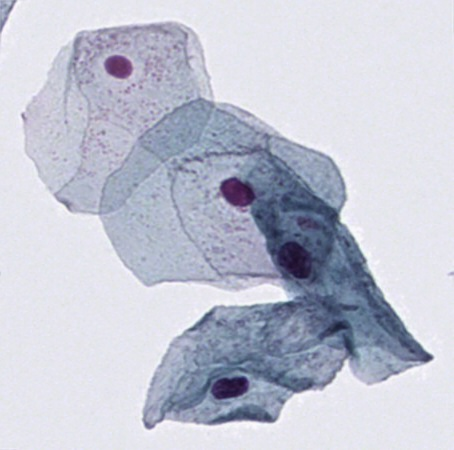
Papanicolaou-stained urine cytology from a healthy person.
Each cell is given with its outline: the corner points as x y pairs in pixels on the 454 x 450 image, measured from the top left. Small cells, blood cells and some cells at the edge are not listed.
Superficial squamous cell at [189 27 175 21 165 21 149 25 119 25 95 31 79 31 72 43 55 57 43 88 31 99 23 112 25 150 36 164 39 176 53 197 68 210 107 215 117 210 161 165 191 150 200 141 213 116 215 105 201 41]
Superficial squamous cell at [107 174 100 194 101 225 114 252 126 262 142 287 150 287 160 282 195 281 204 282 215 290 253 287 259 283 294 289 310 288 323 271 325 258 331 249 336 221 343 211 348 195 347 184 342 175 325 157 278 135 248 108 222 104 211 99 187 102 150 126 132 146 125 162]
Superficial squamous cell at [257 145 244 166 242 182 252 206 255 224 264 236 270 259 281 274 295 318 308 325 320 343 341 351 359 381 380 384 397 373 430 362 429 352 414 339 402 320 389 308 383 297 379 279 356 245 348 226 293 172 276 162]
Superficial squamous cell at [351 330 339 311 323 299 257 305 217 305 191 329 175 338 168 347 152 378 145 399 143 423 148 429 153 429 161 421 223 425 240 421 272 423 278 419 285 402 293 394 317 391 330 384 350 357 353 349]
In this view: 4 superficial squamous cells.